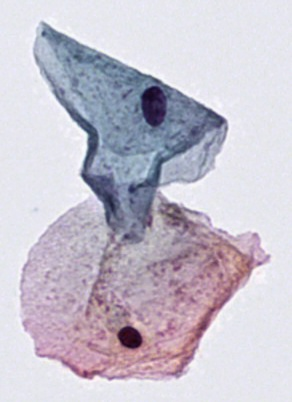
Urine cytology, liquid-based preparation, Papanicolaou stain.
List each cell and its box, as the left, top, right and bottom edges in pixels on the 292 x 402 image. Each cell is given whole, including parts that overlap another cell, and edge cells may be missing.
- left=34, top=23, right=228, bottom=243: superficial squamous cell
- left=20, top=183, right=268, bottom=381: superficial squamous cell
In this view: 2 superficial squamous cells.